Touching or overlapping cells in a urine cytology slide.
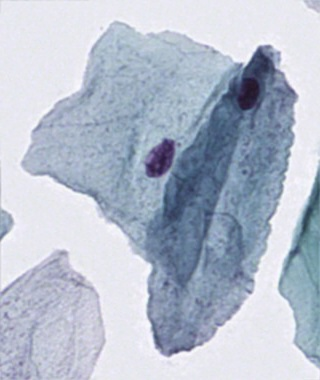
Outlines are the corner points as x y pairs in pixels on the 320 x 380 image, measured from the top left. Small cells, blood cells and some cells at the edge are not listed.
- [114 22 102 34 88 56 82 90 58 102 32 130 30 148 22 160 22 166 28 174 48 176 75 192 92 196 101 216 124 231 136 253 153 264 170 283 184 286 196 272 204 255 218 204 224 196 232 173 244 118 261 102 266 80 276 66 275 61 271 58 253 60 240 67 222 52 177 32 164 30 154 34 138 34 128 24]: superficial squamous epithelial cell
- [270 46 260 47 252 60 229 78 224 92 214 102 200 130 172 165 164 188 162 207 148 228 142 254 152 262 153 268 148 278 146 314 152 325 154 344 159 353 166 356 175 356 206 343 222 324 234 316 256 287 256 271 268 250 273 216 284 194 290 150 294 144 294 107 298 98 278 68 280 54]: superficial squamous epithelial cell
Cells identified: 2 superficial squamous cells.